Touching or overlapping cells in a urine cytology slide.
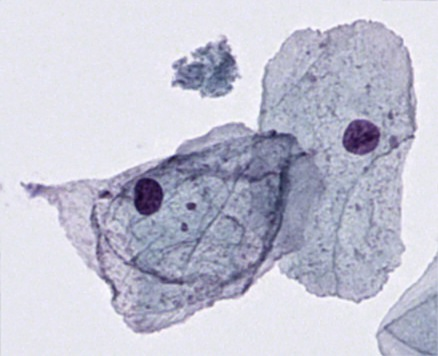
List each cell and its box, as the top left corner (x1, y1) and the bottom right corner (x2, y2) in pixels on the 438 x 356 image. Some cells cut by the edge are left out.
Superficial squamous cells: x1=249, y1=20, x2=417, y2=302; x1=23, y1=122, x2=325, y2=334
Cells identified: 2 superficial squamous cells.